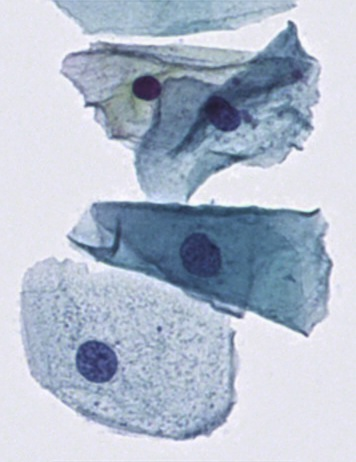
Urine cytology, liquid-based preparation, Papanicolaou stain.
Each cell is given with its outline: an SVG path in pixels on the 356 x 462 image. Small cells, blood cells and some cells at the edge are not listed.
Superficial squamous epithelial cell at d="M61 60L65 72L81 90L88 92L92 97L96 117L115 138L128 142L146 140L171 144L201 141L231 128L258 108H246L253 97L297 83L310 70V64L304 58L289 55L135 41L107 42L96 39L89 41L81 50L65 55Z"
Superficial squamous epithelial cell at d="M294 24H289L271 44L251 57L221 85H212L189 73H178L163 84L156 99L152 121L134 143L138 181L149 198L160 203H182L210 175L230 165L240 163L253 167H270L284 161L294 150L304 147L312 131V108L320 98V64L302 49Z"
Superficial squamous epithelial cell at d="M68 235L69 243L80 254L100 263L138 271L172 283L188 296L210 304L228 317H239L252 311L274 323H280L303 335H310L328 313L332 260L324 245L328 223L319 211L303 213L258 207L95 203L86 210Z"
Superficial squamous epithelial cell at d="M25 274L21 295L22 342L28 368L37 382L55 394L62 403L86 419L123 435H146L183 441L208 435L225 422L238 399L236 377L240 368V357L234 344V327L228 319L229 312L219 301L191 295L141 275H129L120 271L92 274L84 265L75 261L48 259L34 265Z"
4 superficial squamous cells.